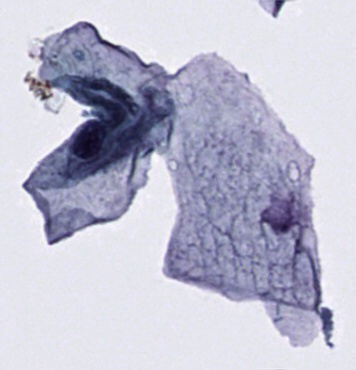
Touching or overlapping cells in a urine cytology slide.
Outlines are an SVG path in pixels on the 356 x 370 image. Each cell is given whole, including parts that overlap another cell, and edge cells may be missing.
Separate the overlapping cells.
In this view: 2 superficial squamous cells.
- d="M91 23L69 28L47 40L42 47L41 62L37 68L54 91L65 92L83 105L90 114L87 123L53 149L21 184L41 214L49 247L56 246L83 229L111 226L122 220L134 195L141 191L151 159L156 154L166 153L172 134L174 106L165 90L167 72L161 67L146 64L121 45L103 41Z": superficial squamous cell
- d="M196 55L169 77L150 98V110L154 116L151 142L166 161L178 203V215L166 247L162 269L171 279L219 293L234 301L264 302L277 329L287 336L294 347H306L313 342L318 333L316 314L322 297L318 238L312 221L314 201L310 175L314 169V159L287 131L280 117L270 109L248 75L236 71L229 62L215 53Z": superficial squamous cell